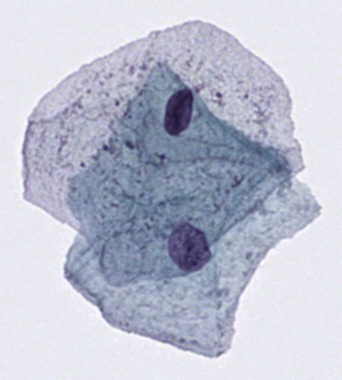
Touching or overlapping cells in a urine cytology slide.
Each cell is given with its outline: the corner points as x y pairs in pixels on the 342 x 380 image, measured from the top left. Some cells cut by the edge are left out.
1. Superficial squamous cell: [200 20 149 34 147 38 131 42 99 60 93 60 61 81 30 113 21 152 23 196 27 202 75 227 85 238 111 247 119 260 154 276 197 268 209 254 211 245 233 224 259 209 286 187 303 168 301 149 293 134 291 98 281 78 269 65 245 50 231 34]
2. Superficial squamous cell: [133 112 119 124 105 150 75 180 71 192 77 212 79 234 67 250 63 274 86 300 100 310 112 327 122 332 153 338 207 358 219 358 233 342 237 305 259 262 275 244 293 236 319 216 321 208 305 184 293 179 283 162 274 154 251 144 211 114 186 106 173 106 158 114 142 110]
In this view: 2 superficial squamous cells.